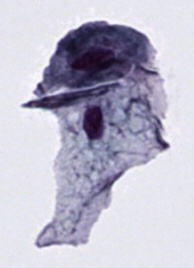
Touching or overlapping cells in a urine cytology slide.
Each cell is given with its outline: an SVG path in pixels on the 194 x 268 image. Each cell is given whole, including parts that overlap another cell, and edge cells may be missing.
1. Superficial squamous epithelial cell: d="M154 46L141 32L127 26H113L100 20L88 22L62 37L43 72L35 95L43 98L55 90L89 88L95 84L113 82L134 68H151L157 60Z"
2. Superficial squamous epithelial cell: d="M153 62H138L123 75L89 90H66L35 98L23 105L25 108H41L53 112L59 120L61 149L55 160V213L35 238L38 247L48 248L53 244L84 245L91 236L96 219L111 202V190L115 181L129 168L146 164L169 148V142L163 134L167 96L161 74Z"
In this view: 2 superficial squamous cells.